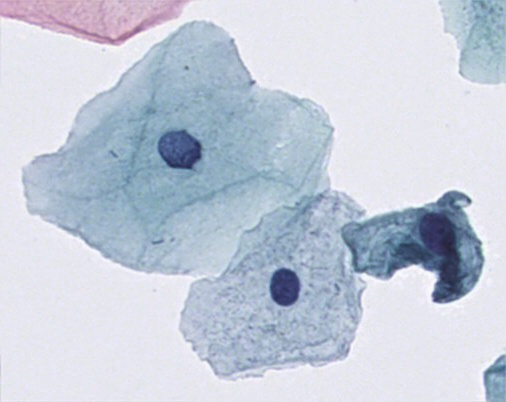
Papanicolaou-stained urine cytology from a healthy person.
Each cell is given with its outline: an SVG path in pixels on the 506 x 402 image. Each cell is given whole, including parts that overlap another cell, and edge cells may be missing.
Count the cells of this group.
In this view: 3 superficial squamous cells.
1. Superficial squamous cell: d="M209 21L185 23L173 35L157 44L122 76L114 88L101 92L82 106L75 117L68 139L58 152L36 157L25 167L23 192L25 205L31 214L75 235L115 263L146 273L202 277L218 275L235 264L247 263L267 255L282 257L294 248L305 231L317 200L329 190L327 161L333 149V127L327 113L315 101L255 85L232 39Z"
2. Superficial squamous cell: d="M469 197L460 191H453L429 205L381 213L350 226L345 232V239L351 251L353 266L359 273H366L382 281L391 279L401 269L421 267L439 277L433 291L435 302L450 303L461 299L474 287L483 271V245L465 214Z"
3. Superficial squamous cell: d="M347 193L330 189L309 200L269 212L256 226L244 233L234 261L221 275L203 277L191 284L182 309L179 329L195 353L210 364L218 378L231 380L258 377L269 369H290L299 365L319 367L348 355L362 312L361 295L365 280L357 273L361 252L365 246V213L363 207Z"